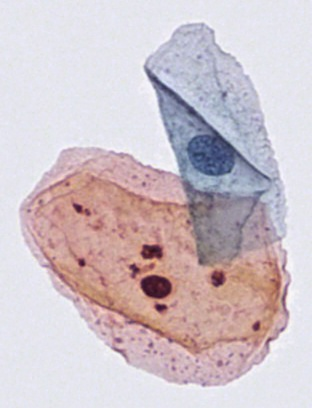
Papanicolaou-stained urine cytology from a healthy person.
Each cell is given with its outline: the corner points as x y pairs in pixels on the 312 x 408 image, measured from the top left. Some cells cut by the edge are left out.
Superficial squamous cell at [196 22 184 24 176 29 170 40 148 57 144 63 144 74 156 91 162 122 176 156 200 260 208 266 221 266 241 252 261 250 281 240 286 232 286 198 253 84 235 57 218 48 212 28]
Superficial squamous cell at [62 151 51 169 24 198 20 208 22 234 31 253 45 267 57 292 74 302 88 328 130 366 146 370 172 384 223 386 261 363 268 356 271 344 290 323 286 296 292 280 288 256 280 240 284 234 282 226 267 206 260 200 244 194 212 194 193 188 184 178 145 166 128 154 99 148 68 148]
2 superficial squamous cells.